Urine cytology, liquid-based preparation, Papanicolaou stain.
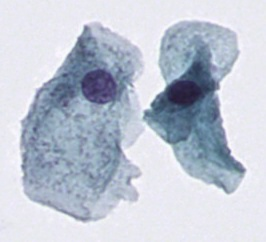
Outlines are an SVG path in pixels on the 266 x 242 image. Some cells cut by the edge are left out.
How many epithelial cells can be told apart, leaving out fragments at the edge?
In this view: 2 superficial squamous cells.
Superficial squamous cell at d="M180 21L170 26L161 38L159 68L167 85L144 113L145 124L168 142L189 175L211 183L231 195L241 185L247 169L232 155L227 145L217 89L237 59V37L231 29H225L221 25L204 21Z"
Superficial squamous cell at d="M101 23H89L85 26L58 72L38 91L21 127V165L25 194L41 205L57 209L80 221H98L122 201H135L138 194L133 184L141 174L130 162L125 150L143 132L141 103L135 90V79L143 70V56L134 44Z"